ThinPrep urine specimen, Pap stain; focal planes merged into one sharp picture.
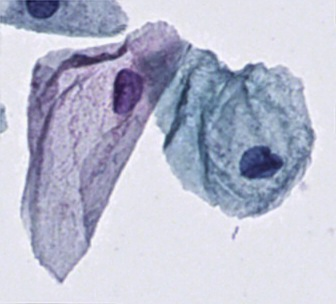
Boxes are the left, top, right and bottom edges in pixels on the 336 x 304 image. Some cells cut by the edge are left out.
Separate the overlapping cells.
2 superficial squamous cells.
1. Superficial squamous epithelial cell: left=143, top=47, right=316, bottom=218
2. Superficial squamous epithelial cell: left=20, top=22, right=189, bottom=282